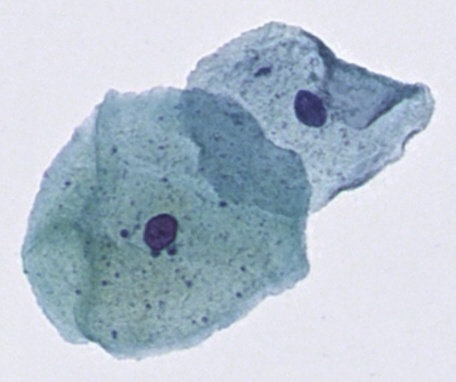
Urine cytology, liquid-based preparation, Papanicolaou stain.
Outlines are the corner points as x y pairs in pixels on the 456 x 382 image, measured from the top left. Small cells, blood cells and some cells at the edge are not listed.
- [272 21 244 33 217 52 206 55 194 67 188 77 188 87 182 91 180 121 189 138 196 143 202 173 223 198 234 203 256 205 280 215 304 217 307 213 319 211 327 206 340 192 362 186 384 167 402 159 406 143 424 131 434 111 434 99 430 89 422 83 401 83 370 72 360 65 346 63 337 59 312 33 294 25]: superficial squamous cell
- [234 100 198 89 154 87 142 93 111 91 94 113 77 128 65 148 52 161 42 177 28 218 28 229 22 246 22 265 37 301 65 339 71 343 98 343 117 359 145 359 194 347 214 332 232 325 250 313 264 297 288 291 307 275 310 263 306 253 306 216 309 212 310 183 306 171 294 153 269 140 254 117]: superficial squamous cell
2 superficial squamous cells.